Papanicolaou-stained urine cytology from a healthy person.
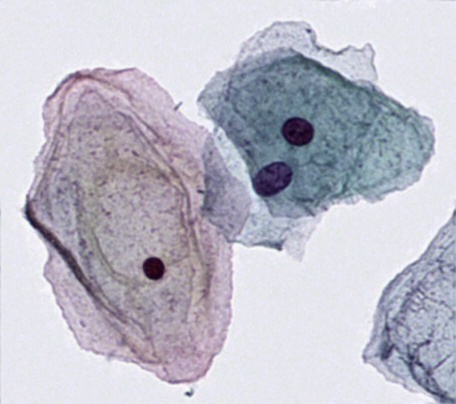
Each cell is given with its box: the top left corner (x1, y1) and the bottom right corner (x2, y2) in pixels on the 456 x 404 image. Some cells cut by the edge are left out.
Superficial squamous cells: x1=201, y1=21, x2=377, y2=257; x1=198, y1=47, x2=438, y2=223; x1=22, y1=68, x2=252, y2=384
In this view: 3 superficial squamous cells.